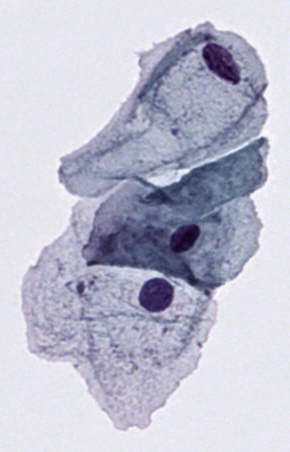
Touching or overlapping cells in a urine cytology slide.
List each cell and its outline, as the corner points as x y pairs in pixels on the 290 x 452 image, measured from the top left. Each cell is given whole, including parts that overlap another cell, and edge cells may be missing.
- [257 52 239 35 221 32 208 22 155 45 140 56 141 78 110 123 92 141 61 158 60 183 73 195 81 198 100 198 121 180 153 178 169 170 203 168 249 150 251 157 247 166 252 162 264 163 269 143 265 138 259 137 269 114 263 96 267 88 267 72]: superficial squamous epithelial cell
- [268 140 263 137 255 138 230 155 186 172 170 174 164 178 120 178 107 188 77 198 73 203 71 219 73 238 80 257 89 262 141 265 169 275 192 287 197 293 211 297 211 292 215 288 231 281 247 267 261 244 264 229 250 197 265 181 270 153]: superficial squamous epithelial cell
- [136 180 123 184 102 202 79 201 73 208 71 224 67 230 44 248 38 260 28 269 21 287 21 307 27 322 27 344 30 351 44 360 72 364 83 376 97 404 120 430 146 428 151 424 154 412 164 405 182 380 197 367 203 344 219 312 214 298 215 288 193 271 173 245 174 234 182 225 182 220 167 209 152 203 144 194 144 189 149 185]: superficial squamous epithelial cell
In this view: 3 superficial squamous cells.